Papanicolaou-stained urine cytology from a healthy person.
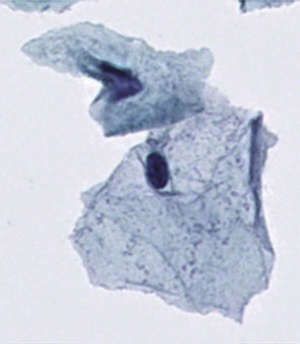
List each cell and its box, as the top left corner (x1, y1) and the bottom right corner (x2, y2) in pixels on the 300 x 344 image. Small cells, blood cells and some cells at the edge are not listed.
Superficial squamous cells: x1=23, y1=22, x2=214, y2=138; x1=70, y1=84, x2=278, y2=322
In this view: 2 superficial squamous cells.